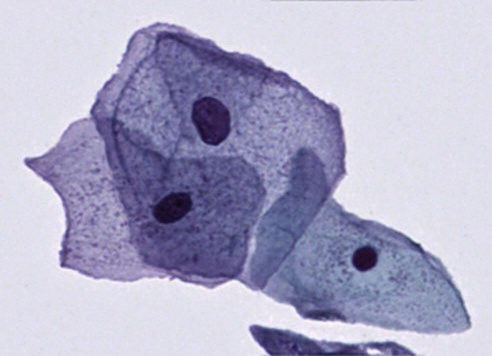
Touching or overlapping cells in a urine cytology slide.
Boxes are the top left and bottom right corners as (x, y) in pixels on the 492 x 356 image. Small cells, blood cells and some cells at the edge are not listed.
- (90, 24), (346, 281): superficial squamous cell
- (24, 116), (267, 288): superficial squamous cell
- (244, 174), (472, 334): superficial squamous cell
3 superficial squamous cells.